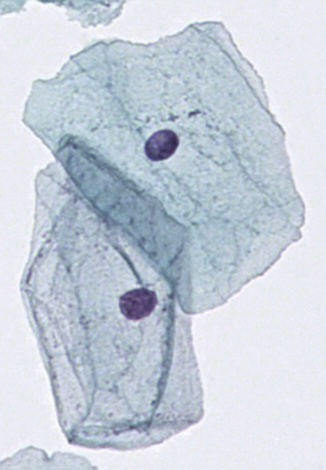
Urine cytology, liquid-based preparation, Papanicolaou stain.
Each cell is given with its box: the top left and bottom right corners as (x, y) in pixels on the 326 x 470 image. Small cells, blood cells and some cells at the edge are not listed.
- (23, 21), (305, 315): superficial squamous cell
- (21, 137), (205, 451): superficial squamous cell
Cells identified: 2 superficial squamous cells.